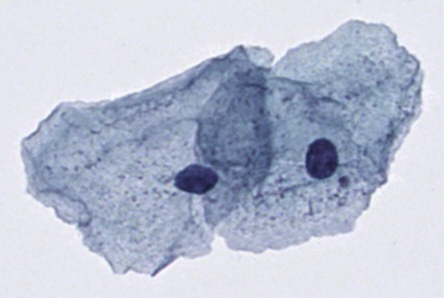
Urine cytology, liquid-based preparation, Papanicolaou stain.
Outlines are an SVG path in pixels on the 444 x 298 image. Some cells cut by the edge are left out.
1. Superficial squamous cell: d="M397 34L390 33L385 26L345 21L326 40L290 49L275 66L243 71L219 86L198 120L196 158L205 183L207 224L223 236L231 247L259 253L264 257L272 251L291 248L314 237H330L357 231L360 217L369 210L373 194L385 183L391 162L410 128L422 114L421 96L425 73L420 68L419 60L407 48H401Z"
2. Superficial squamous cell: d="M271 52L263 47L239 45L221 57L208 59L146 91L110 101L59 104L20 146L29 193L40 203L50 206L62 221L78 228L84 245L108 261L115 273L134 271L156 275L178 257L193 259L208 255L212 249L214 231L238 209L249 192L264 181L274 161V123L268 105L274 61Z"
Cells identified: 2 superficial squamous cells.